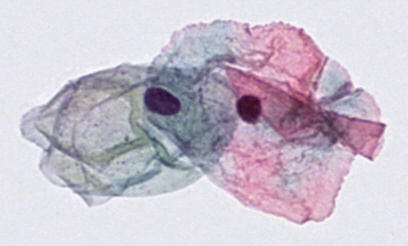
ThinPrep urine specimen, Pap stain; focal planes merged into one sharp picture.
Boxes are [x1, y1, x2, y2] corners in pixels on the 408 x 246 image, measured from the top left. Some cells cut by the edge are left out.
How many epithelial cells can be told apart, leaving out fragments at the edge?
In this view: 2 superficial squamous cells.
- [146, 19, 388, 226]: superficial squamous cell
- [20, 57, 240, 207]: superficial squamous cell